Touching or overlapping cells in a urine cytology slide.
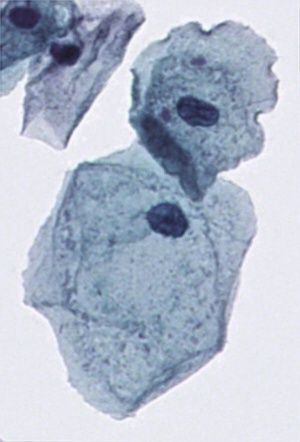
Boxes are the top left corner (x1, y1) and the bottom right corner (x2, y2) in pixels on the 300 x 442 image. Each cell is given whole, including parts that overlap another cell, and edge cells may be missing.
- x1=22, y1=2, x2=144, y2=151: superficial squamous epithelial cell
- x1=128, y1=21, x2=278, y2=197: superficial squamous epithelial cell
- x1=22, y1=132, x2=256, y2=419: superficial squamous epithelial cell
Cells identified: 3 superficial squamous cells.